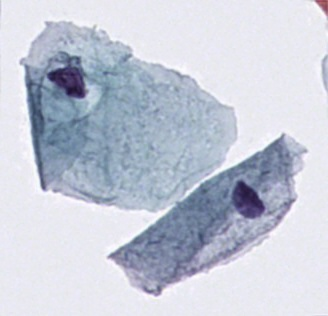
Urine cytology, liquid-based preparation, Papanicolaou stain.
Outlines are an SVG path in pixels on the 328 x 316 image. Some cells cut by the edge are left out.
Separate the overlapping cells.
Cells identified: 2 superficial squamous cells.
1. Superficial squamous epithelial cell: d="M20 60V64L27 69L30 126L36 143L37 163L44 190L67 197L82 196L98 205L168 212L179 207L202 180L225 164L237 141V123L233 106L216 100L191 76L181 75L171 68L153 62L144 63L136 60L130 46L111 41L102 29H84L68 23L45 22V29L31 46L29 55Z"
2. Superficial squamous epithelial cell: d="M304 146L289 136H282L242 164L216 174L158 222L112 252L110 260L124 270L131 285L152 296H160L174 283L182 282L194 274L208 272L215 266L236 260L265 241L295 203L294 176L303 168L306 155Z"